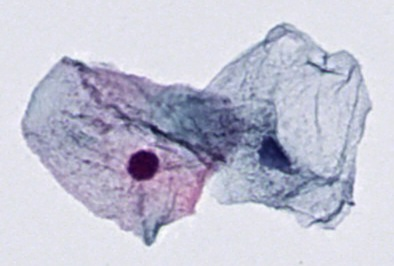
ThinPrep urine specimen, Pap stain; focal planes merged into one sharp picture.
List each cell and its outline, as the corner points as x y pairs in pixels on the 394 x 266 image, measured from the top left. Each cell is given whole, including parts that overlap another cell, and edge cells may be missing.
1. Superficial squamous cell: [281 23 271 29 261 43 253 45 221 69 203 91 193 92 181 109 179 137 198 154 210 171 212 180 209 191 216 202 223 205 263 203 289 212 306 229 316 227 333 231 355 207 353 193 357 174 357 147 373 103 363 79 361 65 356 58 345 51 328 53 301 29 289 23]
2. Superficial squamous cell: [65 57 56 63 34 89 21 123 26 143 68 193 77 197 94 214 113 220 121 229 137 233 144 243 151 245 161 228 195 213 211 178 242 143 247 131 247 119 240 110 209 90 199 91 183 83 159 85 139 75 121 73 111 63 87 65]
Cells identified: 2 superficial squamous cells.